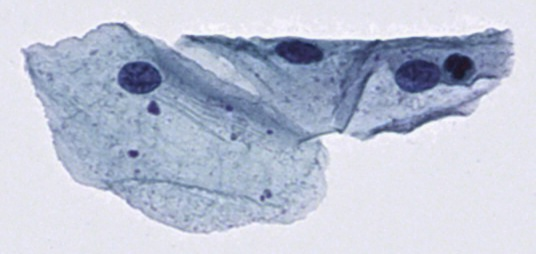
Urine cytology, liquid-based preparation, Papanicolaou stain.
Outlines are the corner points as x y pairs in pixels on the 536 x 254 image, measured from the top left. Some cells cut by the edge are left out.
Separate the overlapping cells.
In this view: 3 superficial squamous cells.
- [513 34 507 29 485 29 464 37 408 37 388 41 360 41 353 47 342 77 340 94 332 117 334 131 367 141 382 133 410 133 420 125 432 121 472 115 478 107 478 101 494 91 510 75 514 67]: superficial squamous cell
- [158 64 167 82 186 96 202 103 215 103 240 111 270 131 278 140 296 143 309 137 344 131 370 78 377 70 380 54 377 44 372 41 183 35 174 43 176 51 171 51]: superficial squamous cell
- [25 49 26 71 46 111 54 149 62 165 80 184 112 191 151 219 190 233 226 231 248 223 288 225 310 214 326 195 324 171 330 163 330 154 321 140 304 133 299 126 267 106 254 93 222 80 197 62 186 59 165 42 138 34 130 25 106 23 79 39 69 37 54 45 34 43]: superficial squamous cell